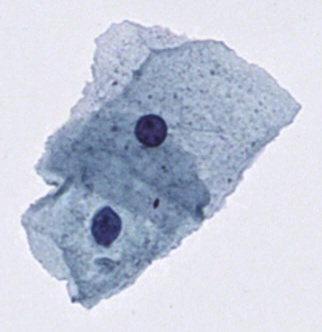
ThinPrep urine specimen, Pap stain; focal planes merged into one sharp picture.
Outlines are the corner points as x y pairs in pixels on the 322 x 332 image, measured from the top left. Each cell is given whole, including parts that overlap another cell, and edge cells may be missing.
- [129 20 107 28 95 37 91 81 85 83 81 98 69 109 68 120 54 142 47 168 52 174 67 178 88 192 99 194 135 211 173 240 185 241 222 206 226 194 240 182 242 173 251 168 277 133 291 124 297 112 302 110 302 105 275 82 268 70 255 61 244 59 226 42 201 42 165 26 144 25]: superficial squamous epithelial cell
- [137 114 92 114 77 117 56 128 44 146 44 155 35 172 46 183 55 183 57 187 31 204 23 217 22 226 29 236 29 245 34 255 43 261 52 276 70 284 70 301 82 304 87 312 97 309 107 299 133 286 156 261 169 257 176 248 182 247 185 239 204 227 207 222 207 204 211 191 207 181 201 177 199 156 177 146 154 123]: superficial squamous epithelial cell
2 superficial squamous cells.